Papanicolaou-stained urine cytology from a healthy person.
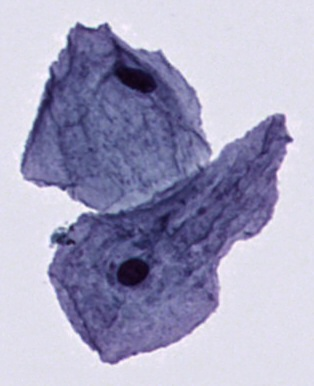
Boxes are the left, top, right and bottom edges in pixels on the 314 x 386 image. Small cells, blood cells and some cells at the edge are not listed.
1. Superficial squamous cell: left=21, top=24, right=213, bottom=221
2. Superficial squamous cell: left=47, top=113, right=291, bottom=365
Cells identified: 2 superficial squamous cells.